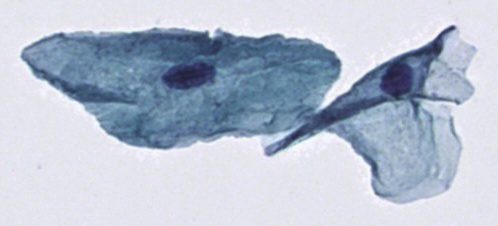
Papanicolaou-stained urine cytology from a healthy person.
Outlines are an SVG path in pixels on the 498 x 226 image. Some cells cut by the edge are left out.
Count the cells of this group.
Cells identified: 2 superficial squamous cells.
- d="M21 51L24 63L39 79L51 83L63 95L81 103L97 117L99 125L109 135L128 145L152 149H178L192 145L195 141L208 143L221 137H258L291 131L306 122L320 108L327 91L341 75L340 59L331 50L315 41L287 39L279 34L253 39L232 35L224 30L213 33L182 29H150L126 33L75 31L49 35Z": superficial squamous cell
- d="M479 50L464 42L458 27H450L426 45L378 65L364 75L334 107L308 119L284 139L268 145L264 152L270 157H276L284 150L330 133L349 142L353 153L371 167L374 190L385 201L406 205L430 197L437 198L451 188L457 173L463 144L454 127L453 110L466 104L476 94L467 70Z": superficial squamous cell